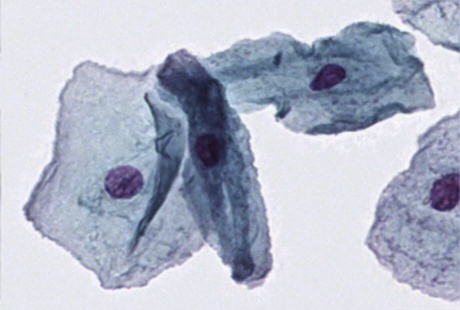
Touching or overlapping cells in a urine cytology slide.
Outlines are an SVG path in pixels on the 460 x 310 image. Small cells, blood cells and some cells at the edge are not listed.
- d="M434 105L432 85L427 78L424 63L416 53L415 37L406 31L371 21L352 23L332 37H320L312 43H303L284 33H272L260 39H242L226 51L196 62L199 83L206 91L220 94L229 106L240 113H251L270 107L278 123L290 131L306 135H335L364 129L394 115L427 111Z": superficial squamous cell
- d="M180 49L170 53L154 72L156 84L148 97V103L158 131V141L163 144L174 128L176 110L180 111L186 122L188 163L182 172V189L192 217L204 241L223 260L233 280L242 287L257 289L272 269V245L252 138L228 98L222 82L205 66L204 61L197 59L188 50Z": superficial squamous cell
- d="M86 61L74 69L72 78L60 94L54 154L24 205V215L40 234L68 250L79 262L94 271L102 287H142L170 267L185 263L209 241L218 220V196L214 188L186 159L190 134L188 114L176 94L160 83L158 74L154 71H121Z": superficial squamous cell
3 superficial squamous cells.